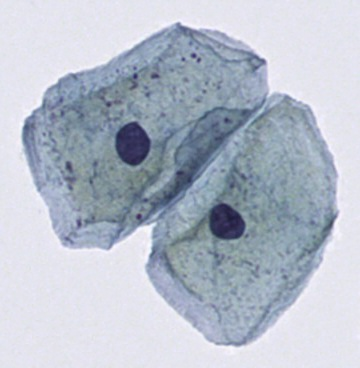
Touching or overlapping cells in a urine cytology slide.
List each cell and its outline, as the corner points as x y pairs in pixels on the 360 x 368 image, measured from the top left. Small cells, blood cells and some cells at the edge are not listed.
Superficial squamous cell at [246 44 220 31 193 30 183 24 174 24 153 34 112 62 98 68 68 74 50 86 40 107 32 112 22 127 22 148 39 194 46 200 54 232 60 242 67 248 108 250 139 226 154 221 158 214 179 201 194 184 194 180 210 166 233 134 261 110 270 90 268 66]
Superficial squamous cell at [280 92 268 96 264 106 256 113 246 114 233 108 220 108 208 113 194 124 176 152 176 171 168 202 152 228 152 250 146 265 149 279 161 297 205 339 219 346 249 345 261 337 293 305 321 263 338 217 338 174 334 158 318 130 314 112 310 107]
2 superficial squamous cells.